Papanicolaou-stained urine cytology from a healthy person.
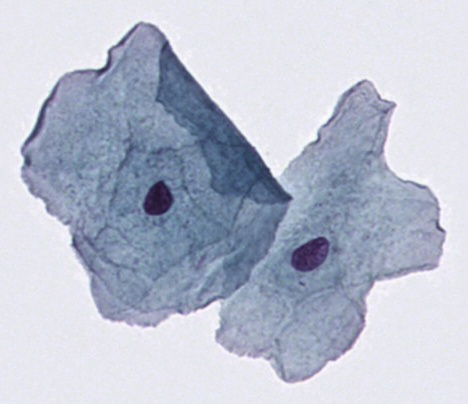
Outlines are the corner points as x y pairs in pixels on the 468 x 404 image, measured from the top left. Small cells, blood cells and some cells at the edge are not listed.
1. Superficial squamous cell: [141 22 129 31 124 40 111 48 108 64 104 70 89 68 69 72 56 82 42 104 32 134 22 144 20 176 32 194 46 204 48 212 70 229 72 248 90 274 90 287 101 313 106 318 118 322 156 326 171 314 190 314 235 293 270 250 276 230 290 205 290 194 272 178 256 148 239 133 189 74 174 50 168 46 165 35 155 25]
2. Superficial squamous cell: [367 80 354 84 340 96 330 120 323 125 315 140 288 164 279 180 266 180 253 189 250 204 236 229 234 248 215 273 216 296 224 302 220 308 216 341 235 356 269 361 274 372 284 382 303 382 318 373 328 362 338 359 351 349 364 329 367 294 376 280 389 280 412 272 432 270 440 264 446 234 440 226 438 198 428 187 400 180 389 170 384 157 384 146 390 118 396 108 392 101 379 97 373 83]
2 superficial squamous cells.